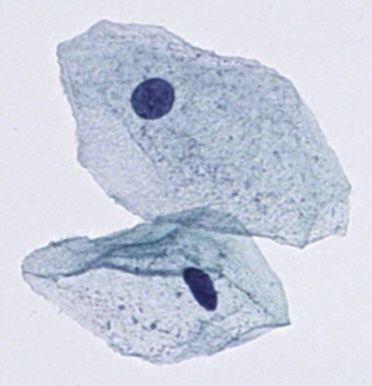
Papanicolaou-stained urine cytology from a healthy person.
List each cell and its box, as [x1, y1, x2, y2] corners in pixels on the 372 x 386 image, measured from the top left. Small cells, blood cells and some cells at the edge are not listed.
Superficial squamous cells: [56, 21, 352, 249]; [22, 207, 290, 365]
Cells identified: 2 superficial squamous cells.